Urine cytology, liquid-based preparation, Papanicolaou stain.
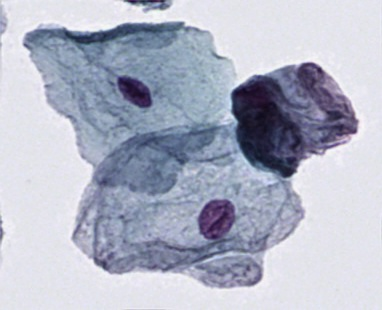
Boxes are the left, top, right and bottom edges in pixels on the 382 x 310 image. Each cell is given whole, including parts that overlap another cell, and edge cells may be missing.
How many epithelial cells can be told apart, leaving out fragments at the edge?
Cells identified: 3 superficial squamous cells.
Superficial squamous epithelial cell at left=23, top=21, right=235, bottom=195
Superficial squamous epithelial cell at left=231, top=63, right=359, bottom=177
Superficial squamous epithelial cell at left=71, top=111, right=305, bottom=277